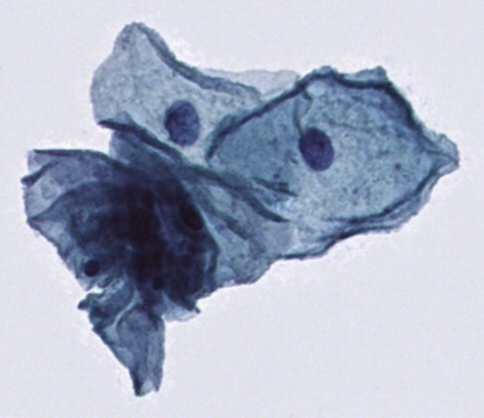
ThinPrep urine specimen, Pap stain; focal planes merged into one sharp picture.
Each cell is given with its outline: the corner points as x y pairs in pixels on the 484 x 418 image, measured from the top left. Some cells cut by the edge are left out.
1. Superficial squamous cell: [126 25 119 33 113 51 94 73 90 85 90 100 96 122 112 132 111 153 137 168 149 179 184 179 196 173 206 175 231 188 266 220 285 226 259 202 254 192 255 189 263 188 270 194 277 195 284 189 283 172 294 156 304 111 300 76 290 69 198 69 173 56 158 33 148 25]
2. Superficial squamous cell: [383 67 372 67 352 75 338 73 330 67 318 67 303 77 286 95 276 98 255 113 236 115 220 125 209 141 204 158 204 174 224 198 219 209 220 216 265 246 276 259 317 259 342 239 356 235 392 233 410 221 427 203 437 180 458 167 460 155 454 143 419 120 407 99 393 86]
3. Superficial squamous cell: [108 138 106 157 111 175 130 211 134 227 150 254 168 272 176 289 185 299 199 300 218 290 251 282 257 277 262 278 287 256 290 247 288 227 283 218 251 186 230 175 155 156 120 136]
4. Superficial squamous cell: [28 151 21 163 22 216 75 285 96 307 119 321 134 324 184 322 195 317 192 314 204 301 218 253 206 241 194 210 175 186 142 165 101 152 65 149]
5. Superficial squamous cell: [125 263 118 275 98 292 86 295 78 307 89 317 94 331 112 349 117 360 128 367 134 393 148 395 157 390 162 381 166 321 162 315 160 294 157 291 142 289 132 278 128 263]
Cells identified: 5 superficial squamous cells.